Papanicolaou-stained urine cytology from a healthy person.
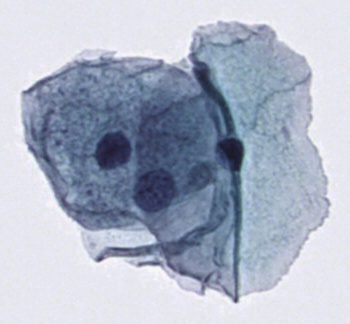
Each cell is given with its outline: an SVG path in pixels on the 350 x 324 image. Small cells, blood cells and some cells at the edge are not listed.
- d="M21 92V122L28 149L35 157L52 193L76 224L95 236L94 231L146 232L184 225L215 201L232 178L234 154L224 114L200 83L180 69L152 59H103L53 72Z": superficial squamous epithelial cell
- d="M216 22L200 26L194 31L189 56L185 62L168 70L144 105L133 148L131 195L133 206L143 226L159 240L167 271L177 281L187 280L202 290H215L237 300L246 294L265 292L280 281L299 256L311 232L328 218L331 202L327 193L329 182L323 170L321 156L307 136L313 117L309 64L301 54L282 43L274 30L265 24Z": superficial squamous epithelial cell
- d="M194 57L164 72L142 99L119 112L93 138L80 165L78 202L86 223L91 261L95 265L150 267L177 287L195 291L205 297L211 283L223 268L232 242L238 177L235 141L223 100L206 62L202 58Z": superficial squamous epithelial cell
Cells identified: 3 superficial squamous cells.